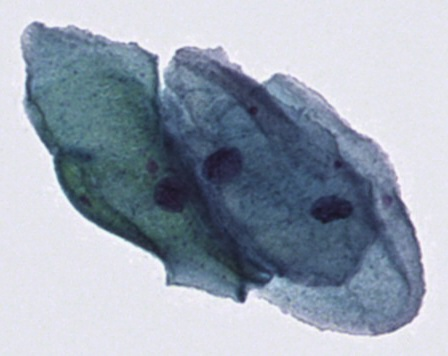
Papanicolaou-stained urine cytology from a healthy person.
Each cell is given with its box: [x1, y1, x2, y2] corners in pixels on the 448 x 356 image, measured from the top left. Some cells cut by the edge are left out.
1. Superficial squamous epithelial cell: [21, 22, 277, 304]
2. Superficial squamous epithelial cell: [149, 44, 387, 292]
3. Superficial squamous epithelial cell: [210, 75, 428, 336]
Cells identified: 3 superficial squamous cells.